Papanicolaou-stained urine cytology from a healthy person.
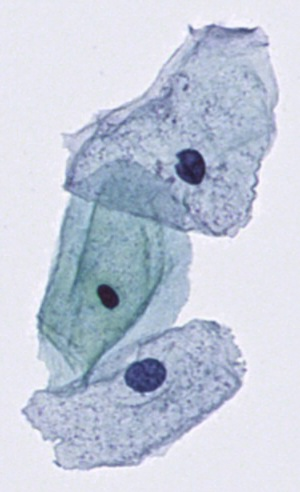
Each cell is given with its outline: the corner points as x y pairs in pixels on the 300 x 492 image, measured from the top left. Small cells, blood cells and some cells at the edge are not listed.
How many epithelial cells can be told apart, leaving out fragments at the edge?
In this view: 3 superficial squamous cells.
1. Superficial squamous epithelial cell: [267 36 260 28 206 26 191 30 184 44 164 64 148 92 130 103 102 111 86 127 65 136 64 146 70 153 70 160 66 164 64 188 71 194 108 210 155 221 172 229 202 232 220 238 236 236 252 218 260 181 260 164 272 148 277 134 274 106 278 101 278 85 268 56]
2. Superficial squamous epithelial cell: [134 162 124 160 102 167 72 192 72 198 66 206 56 253 50 266 45 298 38 313 38 355 50 369 50 388 47 392 54 396 70 396 80 391 93 378 105 357 114 350 124 348 132 356 142 352 151 340 173 327 188 299 192 243 186 233 184 205 172 181]
3. Superficial squamous epithelial cell: [232 332 224 325 210 320 194 320 154 334 134 328 102 352 80 375 67 380 54 380 48 389 34 393 24 408 24 415 44 438 54 444 56 463 68 470 91 470 100 466 134 466 148 458 162 456 178 438 204 422 242 386 246 375 246 363]